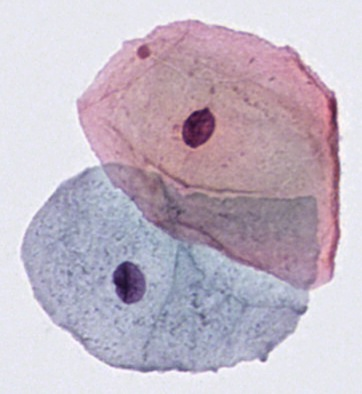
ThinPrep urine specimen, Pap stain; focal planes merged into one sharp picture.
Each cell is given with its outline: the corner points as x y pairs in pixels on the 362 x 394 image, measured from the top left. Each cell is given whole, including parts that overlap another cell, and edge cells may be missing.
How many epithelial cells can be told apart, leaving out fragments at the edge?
In this view: 2 superficial squamous cells.
Superficial squamous cell at [124 42 77 101 81 129 109 181 135 203 147 221 183 245 209 245 239 265 267 273 308 291 331 281 337 268 337 246 341 235 341 135 335 93 304 63 293 47 277 47 251 33 233 31 219 25 207 25 195 19 160 25 145 39 129 39]
Superficial squamous cell at [31 219 24 232 23 263 38 305 54 325 69 332 99 362 117 370 166 374 182 371 190 375 200 372 216 374 219 369 232 368 239 362 250 363 260 360 267 363 271 353 293 334 301 317 309 310 311 287 318 277 318 261 322 253 318 236 319 202 316 195 302 198 215 198 201 193 186 195 176 186 166 183 152 170 115 162 94 165 65 181]